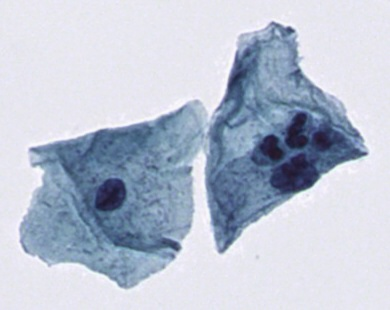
Papanicolaou-stained urine cytology from a healthy person.
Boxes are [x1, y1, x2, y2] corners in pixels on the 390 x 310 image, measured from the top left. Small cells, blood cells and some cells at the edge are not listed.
Superficial squamous cells: [204, 22, 370, 256]; [20, 101, 207, 289]
Cells identified: 2 superficial squamous cells.